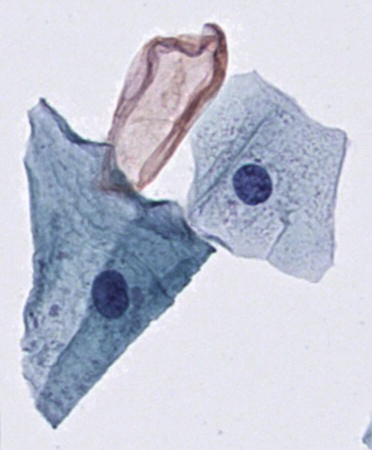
ThinPrep urine specimen, Pap stain; focal planes merged into one sharp picture.
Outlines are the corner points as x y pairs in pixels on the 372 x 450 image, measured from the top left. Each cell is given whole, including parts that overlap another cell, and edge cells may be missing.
- [215 23 206 23 199 35 185 33 175 37 152 38 130 63 108 133 108 149 116 165 131 174 139 187 146 187 153 182 170 155 178 149 196 121 222 91 228 77 228 46 224 31]: superficial squamous cell
- [240 73 231 77 218 97 203 108 190 138 194 157 194 181 186 197 186 217 199 234 239 257 264 259 286 274 316 283 323 278 334 261 336 195 348 149 348 137 342 129 322 126 310 119 293 98 266 83 256 72]: superficial squamous cell
- [41 101 32 108 28 116 30 141 24 157 30 187 34 282 24 306 24 333 20 347 23 352 22 373 33 393 36 408 51 426 58 427 128 345 173 304 216 247 211 239 191 227 180 205 174 201 142 197 117 165 111 146 82 138 70 129 62 115 49 102]: superficial squamous cell
3 superficial squamous cells.